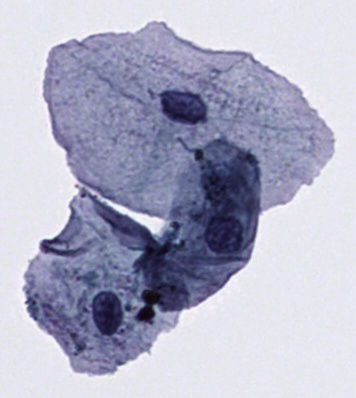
Urine cytology, liquid-based preparation, Papanicolaou stain.
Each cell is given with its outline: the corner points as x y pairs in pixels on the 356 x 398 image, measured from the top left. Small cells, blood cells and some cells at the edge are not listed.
1. Superficial squamous cell: [49 52 44 74 44 97 50 109 52 133 66 153 68 168 84 186 108 201 114 201 133 211 166 219 255 215 263 209 288 203 298 187 312 181 334 154 334 133 308 105 301 90 276 71 264 67 246 51 202 49 174 34 166 24 154 21 138 33 100 33 81 41 61 43]
2. Superficial squamous cell: [227 140 210 142 194 157 190 169 183 175 171 213 160 229 157 241 142 257 142 279 159 306 177 311 194 307 222 289 233 274 248 265 258 231 262 189 260 169 254 157]
3. Superficial squamous cell: [80 191 70 203 70 218 66 227 57 236 41 243 39 253 24 274 26 309 37 326 58 341 75 372 85 375 112 375 122 365 144 355 159 334 176 327 184 300 178 281 150 230 126 213 110 208 89 192]
In this view: 3 superficial squamous cells.